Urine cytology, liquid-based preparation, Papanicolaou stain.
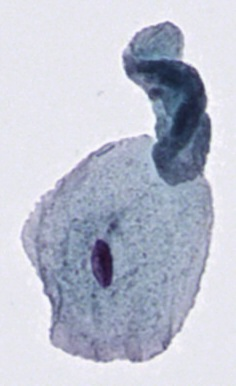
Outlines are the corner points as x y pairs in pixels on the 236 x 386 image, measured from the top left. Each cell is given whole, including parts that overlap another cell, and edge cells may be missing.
1. Superficial squamous epithelial cell: [169 21 142 29 123 51 122 64 126 75 148 93 154 107 158 138 152 157 154 167 168 184 183 185 202 175 210 153 212 123 206 115 208 98 198 71 180 59 184 37 177 26]
2. Superficial squamous epithelial cell: [150 135 134 135 111 141 80 161 40 198 23 227 24 251 39 273 44 291 52 303 49 341 58 349 76 357 98 363 116 359 144 363 165 352 198 297 214 227 212 190 202 174 200 161 190 156 180 145 170 141 154 141]
In this view: 2 superficial squamous cells.